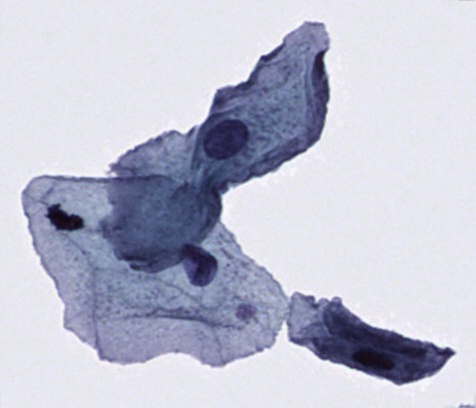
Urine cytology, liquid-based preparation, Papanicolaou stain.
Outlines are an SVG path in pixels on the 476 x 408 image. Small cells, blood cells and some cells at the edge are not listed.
Superficial squamous cell at d="M322 24L307 22L286 36L276 50L259 60L252 76L244 84L226 86L217 92L212 101L210 116L188 136L196 181L204 192L224 194L226 190L246 180L274 171L286 160L310 148L317 140L326 120L330 98V85L324 64V54L330 46V39Z"
Superficial squamous cell at d="M188 135L173 131L152 136L118 156L109 166L107 177L111 174L161 170L178 180L197 182Z"
Superficial squamous cell at d="M24 188L22 206L28 219L30 234L42 266L53 280L64 303V326L92 346L105 362L136 364L161 354L178 352L190 354L208 366L219 368L264 351L277 340L288 313V296L266 268L244 253L230 228L220 220L222 200L219 194L202 182L178 180L161 170H142L111 174L106 178L39 176Z"
Superficial squamous cell at d="M290 299L286 316V333L290 342L303 346L322 360L346 365L368 376L395 384H413L438 374L456 352L453 348L412 340L395 332L376 330L360 321L335 296L316 298L300 292Z"
In this view: 4 superficial squamous cells.